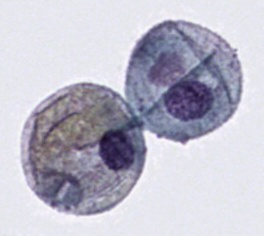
Urine cytology, liquid-based preparation, Papanicolaou stain.
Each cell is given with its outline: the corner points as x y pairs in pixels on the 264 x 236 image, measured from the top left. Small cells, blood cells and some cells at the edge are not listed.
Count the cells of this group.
Cells identified: 2 superficial squamous cells.
1. Superficial squamous cell: [167 20 150 28 134 46 128 60 124 93 130 112 140 126 184 144 210 134 230 120 242 97 242 66 234 48 216 32 183 20]
2. Superficial squamous cell: [78 82 50 94 32 110 22 131 22 168 32 192 54 210 75 216 96 216 121 203 138 181 146 161 146 140 139 118 118 94 106 86]